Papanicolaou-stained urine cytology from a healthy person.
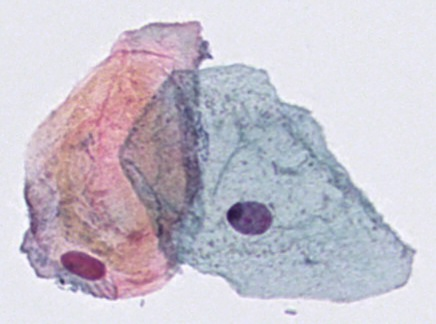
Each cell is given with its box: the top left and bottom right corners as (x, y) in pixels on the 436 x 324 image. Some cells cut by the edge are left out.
Superficial squamous cells: (20, 20), (210, 300); (116, 64), (416, 302)
In this view: 2 superficial squamous cells.